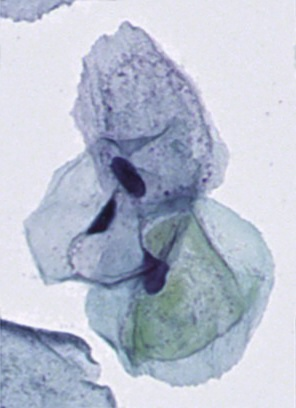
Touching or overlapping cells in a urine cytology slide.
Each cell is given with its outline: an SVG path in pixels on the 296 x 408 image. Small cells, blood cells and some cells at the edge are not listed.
1. Superficial squamous cell: d="M124 22L114 33L101 37L86 54L72 119L86 141L87 153L96 167L100 183L114 194H121L130 200L144 220H157L193 205L222 184L230 153L219 138L200 91L190 76L168 58L147 33L130 22Z"
2. Superficial squamous cell: d="M183 120L172 122L158 136L148 139H100L78 157L63 164L52 175L36 205L24 218L26 242L44 286L70 279L87 288L111 291L132 277L174 262L182 247L201 187V164L191 153L187 126Z"
3. Superficial squamous cell: d="M197 195L167 197L149 215L140 217L132 229L106 245L90 278L83 305V316L87 325L114 353L128 375L134 378L151 377L168 387L183 388L208 384L230 372L247 351L274 281L272 257L258 229L246 223L231 208Z"
Cells identified: 3 superficial squamous cells.